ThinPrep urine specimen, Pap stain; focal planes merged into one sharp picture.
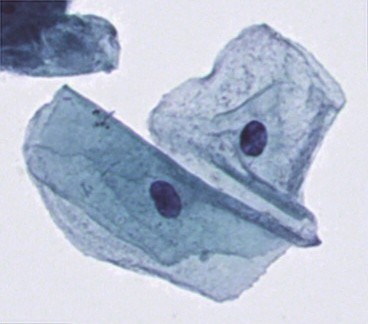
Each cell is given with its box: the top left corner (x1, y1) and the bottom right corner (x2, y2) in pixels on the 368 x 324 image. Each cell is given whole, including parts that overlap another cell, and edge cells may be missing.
Superficial squamous cells: x1=148, y1=24, x2=346, y2=246; x1=22, y1=86, x2=320, y2=302
2 superficial squamous cells.